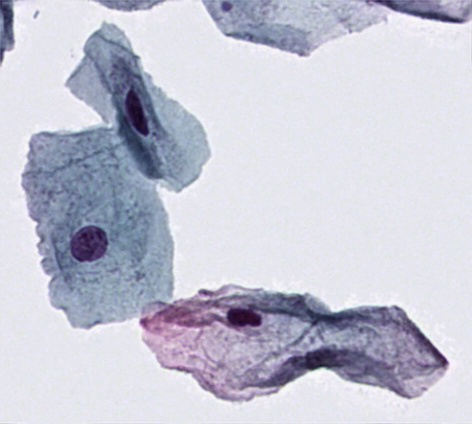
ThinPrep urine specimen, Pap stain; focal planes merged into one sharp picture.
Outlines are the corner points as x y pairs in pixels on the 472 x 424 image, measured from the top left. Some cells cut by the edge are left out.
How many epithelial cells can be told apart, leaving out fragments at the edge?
3 superficial squamous cells.
- [106 24 93 33 85 43 82 60 66 82 66 88 114 126 116 134 145 177 158 182 164 189 180 192 198 180 203 166 210 158 206 131 197 117 180 102 166 96 146 76 139 57 132 50 124 32 114 24]: superficial squamous epithelial cell
- [110 126 94 126 80 132 56 130 37 133 30 138 28 156 20 178 26 196 26 208 30 218 36 222 41 265 50 277 50 304 65 313 71 325 84 330 109 322 132 320 167 306 174 298 174 241 168 212 161 202 156 186 154 151 142 139]: superficial squamous epithelial cell
- [138 315 143 344 154 353 162 368 193 376 203 389 228 402 250 402 270 396 302 374 316 368 333 370 348 382 380 386 402 398 418 398 432 388 448 370 447 360 398 306 364 306 332 314 322 300 309 294 286 294 226 284 217 290 198 290 194 296 175 302 154 298 142 306]: superficial squamous epithelial cell